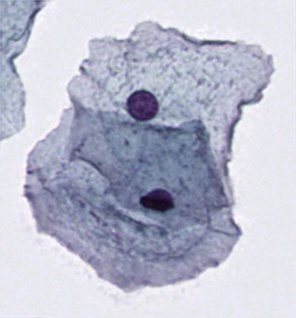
ThinPrep urine specimen, Pap stain; focal planes merged into one sharp picture.
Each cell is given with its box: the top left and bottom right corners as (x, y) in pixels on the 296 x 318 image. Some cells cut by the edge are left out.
Superficial squamous cells: (68, 21), (274, 229); (24, 105), (242, 291)
Cells identified: 2 superficial squamous cells.